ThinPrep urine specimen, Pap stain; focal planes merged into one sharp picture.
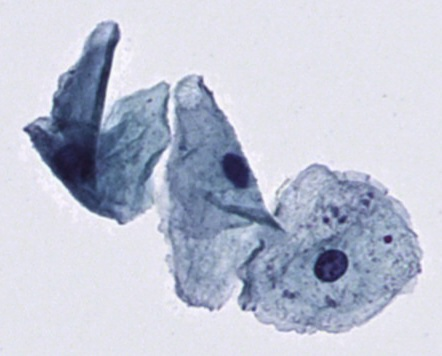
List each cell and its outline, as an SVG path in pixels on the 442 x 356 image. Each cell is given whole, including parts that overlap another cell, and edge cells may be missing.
Superficial squamous cell at d="M105 20L89 30L75 60L57 77L42 115L22 129L39 161L56 183L79 196L106 222L120 226L136 221L158 202L153 192V178L158 161L171 142V84L165 77L148 84L125 99L106 119L104 117L105 91L113 70L121 24Z"
Superficial squamous cell at d="M189 74L173 87V139L163 172L159 214L161 231L169 244L167 264L173 276L176 294L189 306L217 310L231 298L239 282H246L250 278L257 258L265 251L283 244L287 237L265 210L255 174L239 145L233 126L219 110L215 98L200 75Z"
Superficial squamous cell at d="M312 164L286 181L273 199L271 218L261 227V244L239 271L245 285L243 300L261 324L279 331L295 334H345L376 317L393 298L409 293L415 287L423 268V250L411 228L406 208L382 184L363 172H334L323 164Z"
In this view: 3 superficial squamous cells.